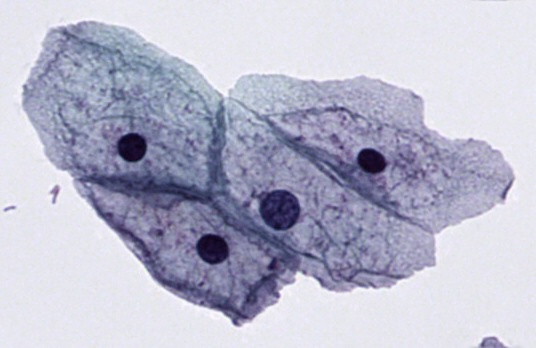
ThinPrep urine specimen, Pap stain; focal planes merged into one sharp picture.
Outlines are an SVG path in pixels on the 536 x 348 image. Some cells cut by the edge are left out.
Superficial squamous epithelial cell at d="M44 38L42 53L25 83L22 108L36 128L44 152L55 167L72 174L78 182L98 184L114 192L136 196L156 206L177 200L211 198L223 192L224 176L220 155L226 138L228 103L195 67L166 54L128 28L108 26L101 22H79L72 26L55 27Z"
Superficial squamous epithelial cell at d="M224 107L226 129L240 114L261 125L279 145L304 156L369 204L412 224L430 236L462 220L487 212L506 197L514 182V172L501 153L481 140H448L424 126V104L418 95L376 78L357 76L347 80L308 82L282 74H249L242 76L235 84Z"
Superficial squamous epithelial cell at d="M238 81L222 105L220 140L212 155V186L206 194L189 198L207 200L230 228L249 240L288 256L298 271L312 276L317 283L335 292H349L354 288H390L404 278H410L418 271L434 265L436 251L433 232L422 221L397 209L358 159V151L364 145L373 141L396 140L399 133L395 128L388 125L373 126L343 103L322 102L320 100L321 89L311 82H301L278 74H251Z"
Superficial squamous epithelial cell at d="M75 183L78 193L90 202L104 222L116 230L129 251L146 266L158 284L182 300L219 310L237 326L248 324L260 312L276 303L282 288L292 282L300 271V256L293 249L273 239L246 210L223 192L201 196L175 192L159 186L131 192L113 184Z"
4 superficial squamous cells.